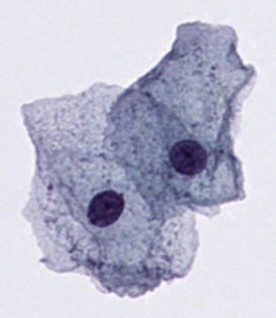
Papanicolaou-stained urine cytology from a healthy person.
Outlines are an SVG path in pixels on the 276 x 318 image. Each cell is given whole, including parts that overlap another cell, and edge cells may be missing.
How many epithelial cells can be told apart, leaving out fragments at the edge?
Cells identified: 2 superficial squamous cells.
1. Superficial squamous cell: d="M230 26L208 25L200 21L178 26L175 41L163 60L150 73L124 89L110 108L104 133V149L146 207L160 217H176L187 211H196L204 217H216L225 204L241 201L246 197L242 164L234 153V143L240 130L242 105L253 90L258 75L255 68L240 59L236 49V32Z"
2. Superficial squamous cell: d="M24 104L20 108V115L36 147V172L28 202L22 211L34 228L45 266L59 273L78 271L87 275L101 292L138 299L162 283L186 277L192 269L198 249L196 219L190 211L186 184L173 165L174 131L153 98L137 88L123 89L112 83H94L91 88L77 95L40 99Z"